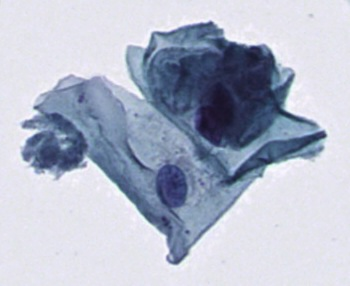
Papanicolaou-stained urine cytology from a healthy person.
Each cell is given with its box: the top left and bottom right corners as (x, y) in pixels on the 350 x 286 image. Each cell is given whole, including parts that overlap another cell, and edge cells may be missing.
- (199, 42), (294, 151): superficial squamous cell
- (126, 22), (327, 185): superficial squamous cell
- (34, 75), (254, 265): superficial squamous cell
Cells identified: 3 superficial squamous cells.